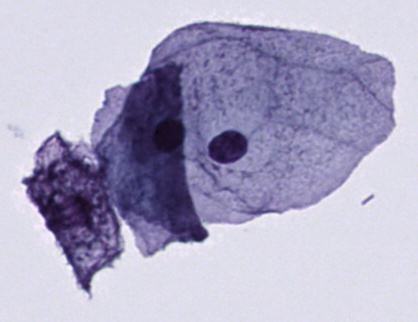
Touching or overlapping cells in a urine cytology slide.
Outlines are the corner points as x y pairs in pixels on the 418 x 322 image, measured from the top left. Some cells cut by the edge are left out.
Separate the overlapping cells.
In this view: 2 superficial squamous cells.
- [121 115 121 126 129 153 147 178 153 209 174 239 187 241 205 225 236 225 265 213 303 209 316 204 337 189 356 164 384 141 395 127 395 69 389 60 380 55 366 53 352 43 322 33 237 23 194 23 173 31 155 47 147 71 129 87]: superficial squamous cell
- [151 61 145 75 134 85 111 87 93 119 91 147 104 167 117 211 128 224 136 246 145 257 153 257 172 241 193 243 204 241 207 235 193 209 185 176 185 124 181 118 183 99 179 73 171 63]: superficial squamous cell